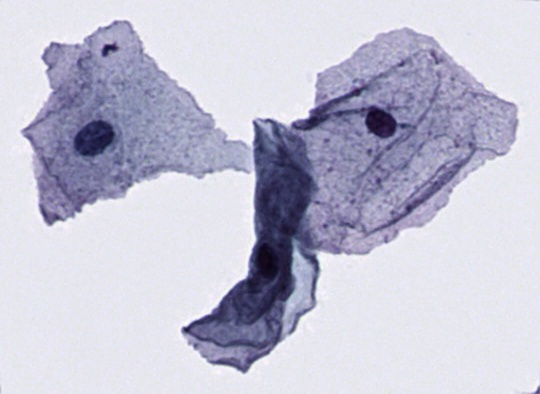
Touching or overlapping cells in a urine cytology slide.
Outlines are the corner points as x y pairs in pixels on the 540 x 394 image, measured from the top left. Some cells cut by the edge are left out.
1. Superficial squamous cell: [128 21 112 22 93 32 82 43 54 43 44 51 48 83 52 91 36 119 22 129 22 135 34 151 32 171 38 186 40 213 49 225 72 217 82 207 98 199 119 199 126 194 132 183 152 180 169 171 206 177 210 173 226 169 252 169 250 145 228 137 217 126 213 117 200 109 196 99 171 80 147 56 141 40]
2. Superficial squamous cell: [515 105 485 90 468 71 453 62 432 37 417 34 410 29 382 33 359 48 351 58 319 75 316 81 316 107 304 119 298 119 288 127 280 123 270 134 268 146 271 160 269 165 260 168 258 173 276 193 280 205 281 233 294 239 305 250 314 253 324 251 366 255 376 247 392 241 403 230 427 224 446 205 456 185 472 171 509 150 518 126 518 110]
3. Superficial squamous cell: [258 117 254 121 252 159 256 175 256 235 263 239 296 241 304 229 306 210 316 191 310 161 303 143 291 128 279 121]
4. Superficial squamous cell: [314 253 296 248 288 241 262 241 256 244 250 258 250 273 247 278 235 284 214 311 182 329 182 336 188 345 212 365 230 367 239 373 246 373 258 359 269 354 282 339 291 334 302 317 316 307 320 265]
Cells identified: 4 superficial squamous cells.